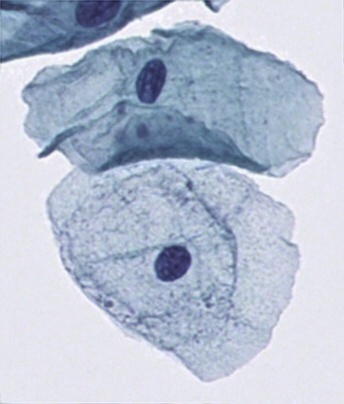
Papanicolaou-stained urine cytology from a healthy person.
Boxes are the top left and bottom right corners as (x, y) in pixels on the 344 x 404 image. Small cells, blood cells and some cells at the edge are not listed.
1. Superficial squamous epithelial cell: (22, 20), (324, 178)
2. Superficial squamous epithelial cell: (46, 141), (300, 382)
Cells identified: 2 superficial squamous cells.